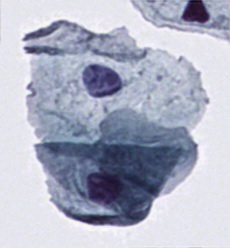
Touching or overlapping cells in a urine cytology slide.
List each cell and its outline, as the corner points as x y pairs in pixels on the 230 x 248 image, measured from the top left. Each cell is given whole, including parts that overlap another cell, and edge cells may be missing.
- [25 34 23 48 31 54 27 116 37 139 43 144 86 152 111 172 151 180 163 173 163 167 150 165 149 158 151 156 174 156 190 138 192 130 207 110 209 96 203 88 201 74 194 65 165 50 139 47 133 42 131 34 123 28 106 34 94 34 75 22 58 20 45 28]: superficial squamous cell
- [195 144 188 134 163 132 146 124 143 129 146 140 143 142 40 142 35 146 35 154 47 174 49 198 64 215 91 226 134 226 149 216 155 198 169 191 188 174 197 155]: superficial squamous cell
In this view: 2 superficial squamous cells.